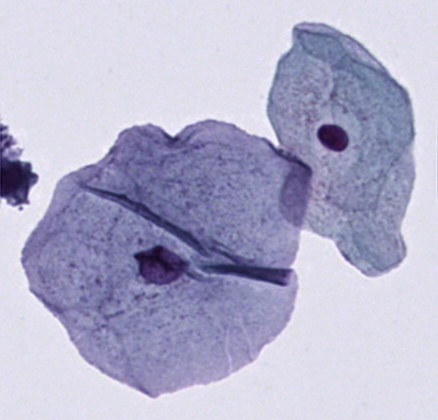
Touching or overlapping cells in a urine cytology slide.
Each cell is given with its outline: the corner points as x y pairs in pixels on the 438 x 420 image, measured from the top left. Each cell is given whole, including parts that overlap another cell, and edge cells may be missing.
1. Superficial squamous epithelial cell: [303 22 293 29 293 46 277 63 275 78 267 98 267 116 277 134 285 161 285 178 277 197 279 208 291 224 329 238 337 244 344 259 365 276 376 278 398 267 407 255 401 222 415 184 415 122 411 100 407 90 392 79 384 65 361 42 329 24]
2. Superficial squamous epithelial cell: [227 122 207 120 191 124 176 138 150 124 128 128 122 132 112 150 100 163 75 170 57 182 50 208 21 250 21 262 31 292 65 326 79 354 109 378 154 398 189 386 216 382 255 360 261 349 283 330 293 314 297 276 291 268 299 247 299 231 311 197 313 175 305 163 268 139 251 136]
2 superficial squamous cells.